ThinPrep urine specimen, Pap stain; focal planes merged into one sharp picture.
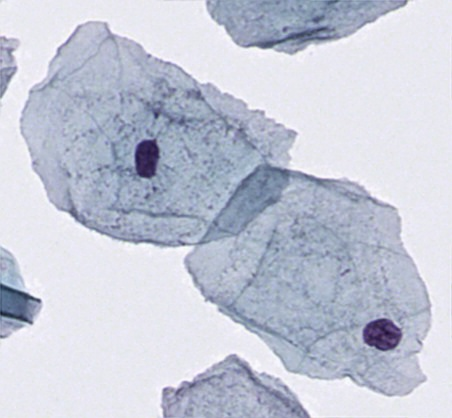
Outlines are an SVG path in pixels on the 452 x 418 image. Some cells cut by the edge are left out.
1. Superficial squamous cell: d="M79 26L53 57L48 77L30 90L20 118V130L29 147L32 168L43 181L49 199L56 207L84 226L115 239L130 243H152L159 247H185L238 235L280 197L288 176L290 147L296 139L294 130L272 121L264 112L250 109L239 98L220 93L214 85H198L179 66L152 57L136 42L114 35L103 21H92Z"
2. Superficial squamous cell: d="M250 174L241 182L225 208L214 219L201 244L191 249L184 259V265L200 293L226 317L258 335L278 355L284 369L290 373L322 381L351 379L362 387L389 397H404L422 385L426 378L420 369L418 355L432 326V312L426 286L402 245V223L396 209L370 195L358 183L345 179H320L276 165H266Z"
In this view: 2 superficial squamous cells.